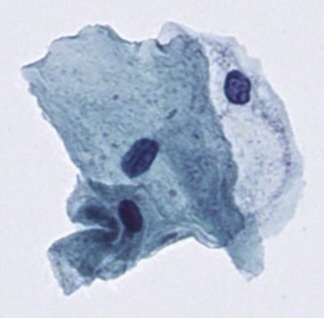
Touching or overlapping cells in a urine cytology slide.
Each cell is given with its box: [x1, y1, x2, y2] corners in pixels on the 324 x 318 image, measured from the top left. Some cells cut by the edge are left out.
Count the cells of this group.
Cells identified: 3 superficial squamous cells.
1. Superficial squamous cell: [22, 23, 260, 249]
2. Superficial squamous cell: [148, 26, 306, 280]
3. Superficial squamous cell: [47, 173, 194, 294]